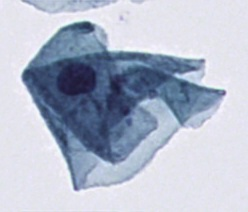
Urine cytology, liquid-based preparation, Papanicolaou stain.
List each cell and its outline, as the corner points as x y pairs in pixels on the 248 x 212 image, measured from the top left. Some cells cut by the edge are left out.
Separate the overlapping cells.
In this view: 2 superficial squamous cells.
Superficial squamous epithelial cell at [202 60 127 50 108 52 104 30 92 22 80 22 57 31 22 72 22 80 44 122 62 148 73 186 77 190 88 190 127 181 152 160 178 129 183 126 198 128 216 112 224 100 224 90 207 88 200 84 204 72]
Superficial squamous epithelial cell at [22 71 25 84 37 100 66 124 95 157 112 165 120 165 156 131 155 121 138 108 144 101 158 99 176 120 186 126 196 127 214 117 230 96 228 91 183 81 183 76 202 72 206 68 206 61 182 55 106 52 31 65]